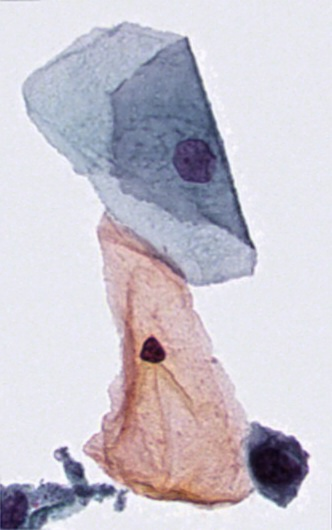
ThinPrep urine specimen, Pap stain; focal planes merged into one sharp picture.
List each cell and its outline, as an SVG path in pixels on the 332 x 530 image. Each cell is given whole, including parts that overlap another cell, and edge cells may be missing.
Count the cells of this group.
In this view: 2 superficial squamous cells and 1 urothelial cell.
Superficial squamous cell at d="M27 78L22 90L27 115L51 146L66 156L75 170L92 181L107 211L126 227L140 250L168 266L187 284L196 287L252 275L258 261L256 247L242 217L224 143L186 37L166 31H155L135 23L97 27Z"
Superficial squamous cell at d="M106 211L98 221L96 236L104 257L106 301L120 336V370L108 389L112 407L103 417L99 433L87 442L84 449L106 475L140 497L156 501H178L202 509H221L238 504L254 493L246 461L250 423L248 415L236 399L232 381L214 355L212 341L195 311L187 279L179 266L161 254L144 235Z"
Urothelial cell at d="M253 423L246 435L244 447L246 467L255 487L262 495L280 507H288L296 499L308 477V454L299 440L292 435Z"